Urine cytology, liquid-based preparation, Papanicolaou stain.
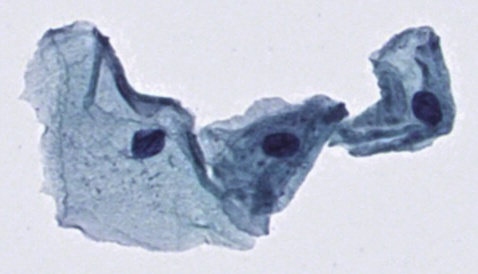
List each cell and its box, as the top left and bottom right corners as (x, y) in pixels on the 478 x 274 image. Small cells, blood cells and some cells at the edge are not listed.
Superficial squamous cell at (327, 25), (457, 157)
Superficial squamous cell at (194, 95), (347, 237)
Superficial squamous cell at (25, 21), (269, 251)
3 superficial squamous cells.